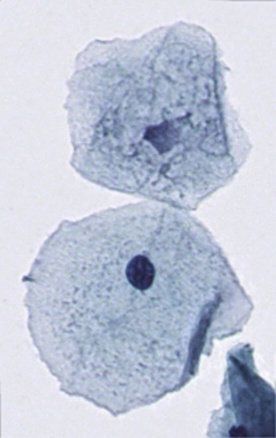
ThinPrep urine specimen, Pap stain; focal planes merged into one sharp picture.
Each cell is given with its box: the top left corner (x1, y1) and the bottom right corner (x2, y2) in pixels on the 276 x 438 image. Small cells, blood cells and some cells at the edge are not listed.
Superficial squamous cells: x1=66, y1=23, x2=252, y2=211; x1=24, y1=199, x2=254, y2=415
Cells identified: 2 superficial squamous cells.